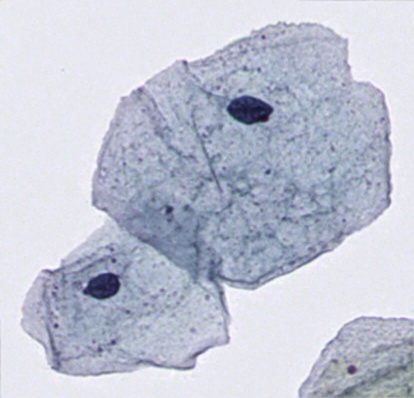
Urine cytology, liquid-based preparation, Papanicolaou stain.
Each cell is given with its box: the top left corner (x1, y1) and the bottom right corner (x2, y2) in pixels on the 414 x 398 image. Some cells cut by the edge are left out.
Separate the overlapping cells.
Cells identified: 2 superficial squamous cells.
Superficial squamous cell at x1=91, y1=23, x2=392, y2=289
Superficial squamous cell at x1=21, y1=201, x2=231, y2=377